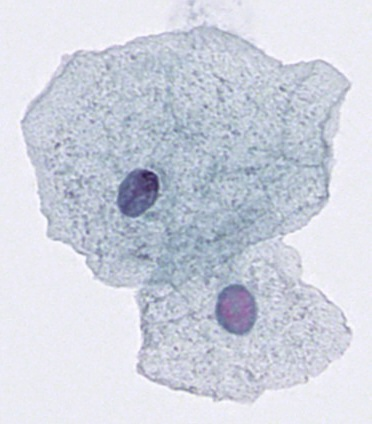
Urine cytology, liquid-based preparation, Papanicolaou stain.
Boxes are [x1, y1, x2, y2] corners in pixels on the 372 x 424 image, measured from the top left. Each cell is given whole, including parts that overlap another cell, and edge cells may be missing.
Superficial squamous cell at [22, 24, 350, 290]
Superficial squamous cell at [136, 210, 352, 404]
In this view: 2 superficial squamous cells.